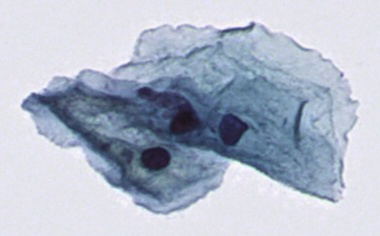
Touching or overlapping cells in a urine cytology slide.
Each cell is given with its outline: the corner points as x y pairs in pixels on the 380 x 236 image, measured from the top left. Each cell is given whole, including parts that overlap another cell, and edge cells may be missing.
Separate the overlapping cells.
Cells identified: 2 superficial squamous cells.
- [139 36 134 46 133 58 128 64 121 66 114 76 136 84 136 105 165 136 185 146 216 152 224 158 250 165 304 194 326 202 339 201 344 193 344 154 348 146 348 134 358 116 358 104 351 94 347 79 333 63 315 50 300 46 291 37 270 32 256 22 240 28 223 30 197 28 188 24 159 26]: superficial squamous cell
- [23 104 36 122 36 128 41 135 58 146 82 148 91 167 116 188 126 190 137 205 156 214 169 214 190 207 218 188 226 176 228 158 224 155 224 136 220 130 217 106 182 78 163 76 143 82 126 76 104 76 96 71 84 70 74 78 54 77 43 91 28 97]: superficial squamous cell